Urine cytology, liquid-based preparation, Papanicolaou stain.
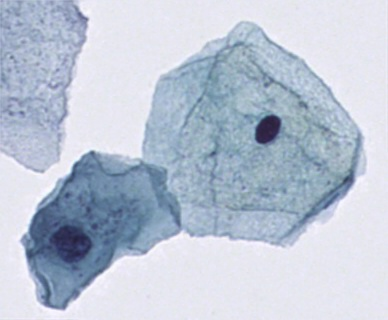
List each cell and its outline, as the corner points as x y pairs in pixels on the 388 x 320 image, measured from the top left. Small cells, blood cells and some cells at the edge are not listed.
1. Superficial squamous cell: [237 24 228 36 208 42 182 66 164 74 157 82 142 141 142 157 157 180 162 202 176 212 187 234 224 236 234 240 260 240 288 248 310 224 324 222 331 217 337 203 346 196 358 176 365 172 364 140 348 112 302 58 275 44 254 22]
2. Superficial squamous cell: [160 167 119 154 89 152 77 161 69 175 64 176 40 202 30 222 30 229 22 239 22 246 26 250 28 270 41 305 52 310 68 308 96 276 112 266 120 256 142 256 159 241 181 231 180 207 176 196 170 192 165 171]
2 superficial squamous cells.